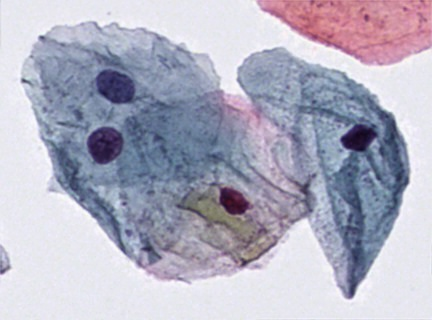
Papanicolaou-stained urine cytology from a healthy person.
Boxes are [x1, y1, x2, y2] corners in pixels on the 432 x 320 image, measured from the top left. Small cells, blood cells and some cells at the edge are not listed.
Superficial squamous epithelial cell at [20, 22, 234, 268]
Superficial squamous epithelial cell at [236, 47, 410, 301]
Superficial squamous epithelial cell at [117, 91, 318, 284]
In this view: 3 superficial squamous cells.